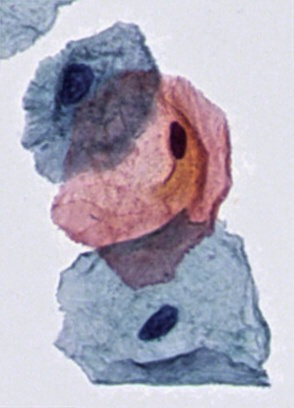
Papanicolaou-stained urine cytology from a healthy person.
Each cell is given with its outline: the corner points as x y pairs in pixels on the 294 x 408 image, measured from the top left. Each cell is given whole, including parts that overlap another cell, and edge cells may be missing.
Superficial squamous epithelial cell at [139 26 129 22 117 22 101 33 70 41 59 54 42 60 37 66 37 72 22 100 25 128 21 134 21 144 32 154 35 170 42 177 53 182 65 182 85 172 110 170 127 157 138 135 156 116 163 77]
Superficial squamous epithelial cell at [156 69 131 70 116 74 101 83 77 115 71 134 68 172 49 211 51 220 73 242 97 250 118 277 133 288 146 288 169 281 186 255 221 228 221 222 217 218 219 208 233 185 229 120 224 112 203 96 189 80 180 76 163 76]
Superficial squamous epithelial cell at [242 237 228 231 218 220 200 218 186 212 175 216 147 235 111 242 100 249 78 255 74 263 61 272 57 304 65 320 55 346 82 367 87 378 99 386 221 384 269 387 271 381 263 370 263 364 271 352 271 331 259 310 259 292 253 280]
Cells identified: 3 superficial squamous cells.